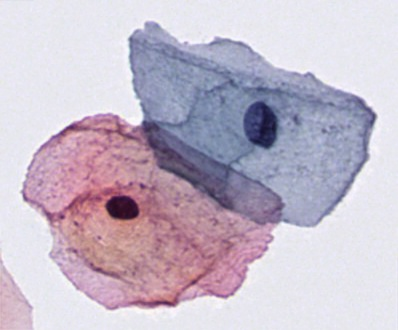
Papanicolaou-stained urine cytology from a healthy person.
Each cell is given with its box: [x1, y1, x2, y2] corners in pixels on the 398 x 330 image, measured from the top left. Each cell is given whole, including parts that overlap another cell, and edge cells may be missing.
Superficial squamous cells: [129, 21, 377, 227]; [23, 113, 283, 311]
Cells identified: 2 superficial squamous cells.